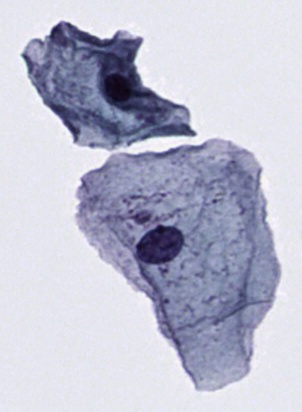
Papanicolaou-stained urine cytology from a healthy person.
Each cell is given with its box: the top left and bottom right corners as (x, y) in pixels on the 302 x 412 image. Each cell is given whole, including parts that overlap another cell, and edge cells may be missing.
Superficial squamous cells: (23, 22), (195, 150); (75, 138), (281, 392)
Cells identified: 2 superficial squamous cells.